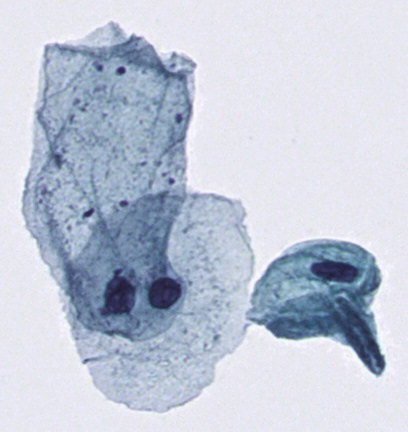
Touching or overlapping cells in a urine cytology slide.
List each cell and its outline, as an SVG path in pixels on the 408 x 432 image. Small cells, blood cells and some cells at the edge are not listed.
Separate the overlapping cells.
In this view: 3 superficial squamous cells.
Superficial squamous cell at d="M112 22L79 42L49 44L44 48L40 90L34 108V146L22 196V214L28 232L38 242L44 262L93 331L120 340H143L166 325L174 316L176 309L174 279L166 261V238L188 196L186 130L194 110L196 67L191 59L182 54L157 55L148 41L140 36L126 35Z"
Superficial squamous cell at d="M242 202L212 192H190L183 186L152 192L136 200L116 216H110L98 224L90 240L65 267L60 276V286L72 337L82 364L88 368L92 380L104 396L133 410L167 412L195 399L214 380L219 360L236 350L243 341L250 320L248 291L254 277L255 261L246 228V210Z"
Superficial squamous cell at d="M266 266L250 296L248 319L252 324H258L286 340L332 338L352 348L373 373H383L384 360L377 344L376 326L370 310L382 275L376 260L368 250L343 240H307L292 245Z"